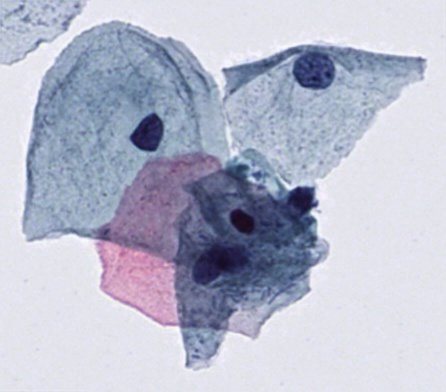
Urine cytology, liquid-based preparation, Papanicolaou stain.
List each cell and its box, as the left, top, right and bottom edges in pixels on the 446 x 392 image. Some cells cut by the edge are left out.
Superficial squamous cell at left=223, top=44, right=427, bottom=186
Superficial squamous cell at left=21, top=20, right=229, bottom=258
Superficial squamous cell at left=94, top=152, right=326, bottom=338
Superficial squamous cell at left=174, top=150, right=317, bottom=373
In this view: 4 superficial squamous cells.